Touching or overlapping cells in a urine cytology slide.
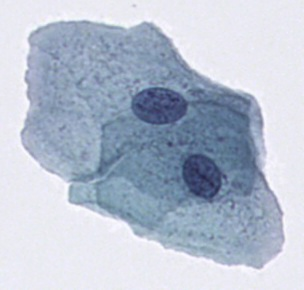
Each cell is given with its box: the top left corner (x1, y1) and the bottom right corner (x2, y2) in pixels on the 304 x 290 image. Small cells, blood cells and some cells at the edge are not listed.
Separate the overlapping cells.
Cells identified: 2 superficial squamous cells.
Superficial squamous cells: x1=20, y1=21, x2=264, y2=205; x1=70, y1=95, x2=286, y2=269